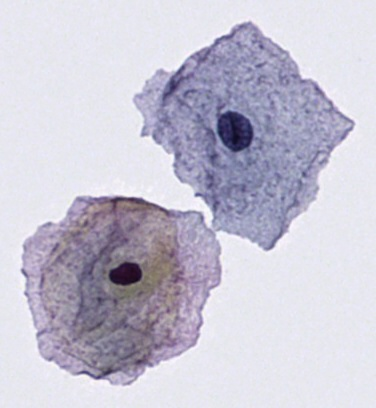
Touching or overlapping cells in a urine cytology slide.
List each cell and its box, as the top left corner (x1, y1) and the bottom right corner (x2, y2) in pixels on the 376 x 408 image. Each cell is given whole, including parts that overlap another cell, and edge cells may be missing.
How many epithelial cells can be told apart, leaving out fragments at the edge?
2 superficial squamous cells.
- x1=139, y1=22, x2=354, y2=250: superficial squamous cell
- x1=22, y1=196, x2=222, y2=386: superficial squamous cell